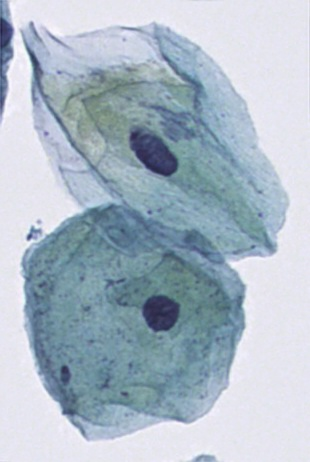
ThinPrep urine specimen, Pap stain; focal planes merged into one sharp picture.
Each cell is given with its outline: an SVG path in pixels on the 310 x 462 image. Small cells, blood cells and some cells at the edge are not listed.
Superficial squamous epithelial cell at d="M25 25V44L33 67L31 97L36 133L61 187L121 251L144 253L179 247L191 249L218 263H230L247 257H269L277 251L275 237L285 223L289 207L287 192L279 181V175L259 147L246 105L223 71L205 51L173 30L157 23L136 29L109 27L70 37H56L35 23Z"
Superficial squamous epithelial cell at d="M119 203L99 206L74 215L59 225L52 234L26 250L21 261V272L25 281L23 320L37 373L64 415L82 436L90 441L114 439L159 421L191 423L203 417L229 383L233 357L245 329V286L235 271L197 235H176L129 206Z"
In this view: 2 superficial squamous cells.